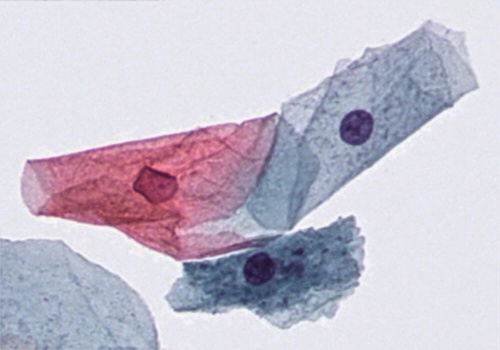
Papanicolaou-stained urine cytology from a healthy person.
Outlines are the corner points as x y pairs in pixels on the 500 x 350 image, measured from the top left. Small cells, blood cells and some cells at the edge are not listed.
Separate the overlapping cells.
Cells identified: 3 superficial squamous cells.
- [462 31 448 29 437 21 426 21 398 43 369 47 356 61 342 59 332 77 281 107 267 156 248 198 248 209 266 231 292 229 308 211 375 164 408 135 454 105 461 96 475 90 478 79 471 69 466 36]: superficial squamous cell
- [318 163 314 153 299 134 280 116 270 115 237 124 200 127 182 133 108 145 60 157 31 159 22 169 20 193 22 201 34 216 56 217 94 227 112 227 150 250 180 261 194 261 246 246 253 234 260 229 288 230 306 208]: superficial squamous cell
- [364 237 353 217 344 217 322 229 305 229 288 235 260 235 220 259 190 261 184 264 184 275 171 287 166 299 168 305 180 313 224 313 244 307 280 329 288 329 301 321 330 319 336 314 341 301 353 294 358 287 364 269]: superficial squamous cell